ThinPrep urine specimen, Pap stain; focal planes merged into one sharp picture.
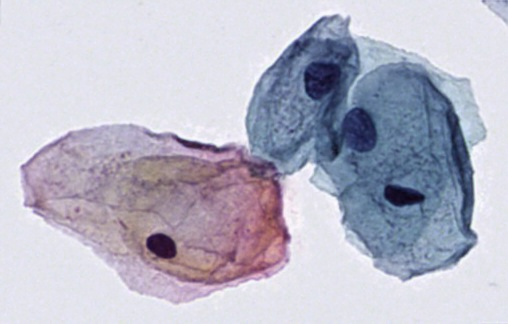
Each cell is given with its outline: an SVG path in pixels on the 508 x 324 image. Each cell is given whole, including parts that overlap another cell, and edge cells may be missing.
- d="M341 14L324 17L294 40L257 82L248 104L246 131L251 149L256 155L271 161L284 174H293L308 163L317 162L322 158L324 143L344 114L348 88L359 76L360 64L356 43L348 32L347 18Z": superficial squamous epithelial cell
- d="M297 39L294 46L299 59L310 73L320 109L318 145L311 185L336 202L342 222L351 238L368 254L406 269L410 251L437 208L452 172L466 154L486 136L478 117L473 88L458 73L449 74L432 63L395 50L382 41L310 36Z": superficial squamous epithelial cell
- d="M415 60L390 61L362 71L351 81L343 99L329 116L321 134L316 159L332 177L340 208L354 239L376 268L395 281L441 272L455 260L472 253L478 244L473 229L475 168L463 130L447 93L438 90L431 83L424 66Z": superficial squamous epithelial cell
- d="M20 170L26 206L53 227L91 247L116 270L128 288L138 294L156 296L173 304H186L228 286L270 278L280 272L290 258V232L282 211L280 171L270 158L257 154L243 144H204L184 140L168 132L154 134L135 124H108L98 128L74 130L37 151Z": superficial squamous epithelial cell
Cells identified: 4 superficial squamous cells.